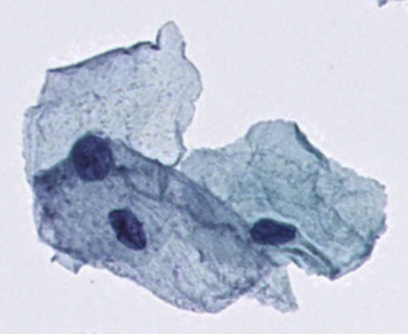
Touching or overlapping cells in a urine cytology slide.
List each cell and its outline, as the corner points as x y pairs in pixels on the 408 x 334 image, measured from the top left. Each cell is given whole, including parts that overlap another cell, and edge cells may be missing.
Superficial squamous cell at [174 22 164 24 155 41 141 41 124 49 111 49 74 65 51 69 46 73 39 100 22 119 22 155 26 165 26 177 34 192 34 219 38 235 45 244 52 245 63 253 72 254 80 262 102 267 105 256 116 247 134 247 160 240 170 232 171 220 178 214 186 217 198 229 207 253 216 261 221 261 223 248 244 242 243 229 230 209 202 187 184 179 176 169 184 157 182 136 194 117 194 105 200 97 202 83 199 73 186 56 182 33]
Superficial squamous cell at [270 119 252 125 243 138 232 145 219 149 196 149 187 154 176 170 166 171 164 192 185 213 190 222 190 239 202 255 226 267 256 271 260 277 255 291 256 297 285 313 292 313 296 308 296 301 286 283 286 265 296 265 309 274 338 279 352 273 368 261 374 245 386 233 388 223 384 208 388 197 382 183 363 177 323 156 306 139 294 121]
Superficial squamous cell at [33 181 34 221 38 237 42 242 56 248 64 265 73 271 85 263 106 269 150 289 168 304 196 313 218 313 245 295 256 295 273 273 284 272 284 267 272 263 255 244 228 203 174 167 140 155 114 141 98 137 86 138 65 161 40 174]
Cells identified: 3 superficial squamous cells.